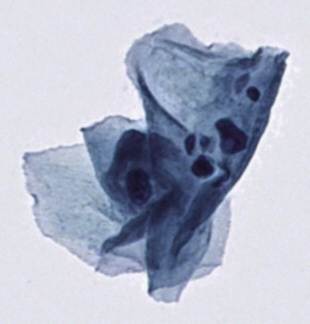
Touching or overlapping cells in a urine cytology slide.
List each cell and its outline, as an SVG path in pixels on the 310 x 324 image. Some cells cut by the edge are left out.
- d="M286 49L266 47L249 52L229 44L203 45L180 23H171L156 29L129 46L126 54V73L145 104L149 126L154 200L145 231L149 297L153 301L176 304L182 299L209 244L214 214L244 177L250 159L269 127L289 56Z": superficial squamous epithelial cell
- d="M22 154L23 179L32 198V208L39 229L68 253L101 274L140 275L147 268L155 276L169 275L193 280L210 273L223 262L228 252L226 249L230 237L229 198L216 180L201 178L190 168L184 151L164 123L109 116L80 128L81 143L59 145Z": superficial squamous epithelial cell
2 superficial squamous cells.